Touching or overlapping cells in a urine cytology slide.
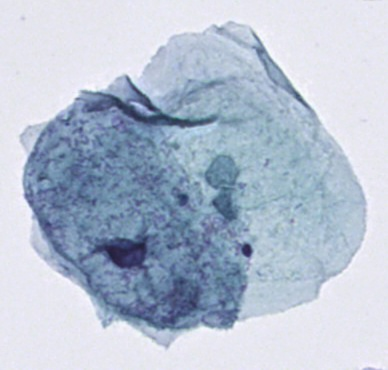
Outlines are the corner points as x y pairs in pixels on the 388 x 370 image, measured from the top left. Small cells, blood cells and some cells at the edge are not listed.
1. Superficial squamous epithelial cell: [245 25 224 23 201 33 180 33 155 54 138 85 128 75 122 75 104 91 83 91 69 108 34 130 29 159 24 167 24 193 34 211 32 245 46 263 90 291 104 325 110 325 118 319 128 321 130 318 126 313 115 310 111 302 103 301 93 290 97 272 103 268 108 270 110 281 121 285 137 303 157 316 173 321 190 321 194 327 203 325 224 331 235 324 236 319 279 313 314 301 323 282 344 271 360 247 366 233 366 201 362 187 334 139 320 125 312 107 296 93 278 65 270 59 257 34]
2. Superficial squamous epithelial cell: [20 132 19 144 30 163 30 189 36 213 55 250 97 294 120 309 159 347 164 347 178 333 193 328 224 323 233 326 252 273 253 236 248 214 233 194 204 169 160 110 128 87 109 84 95 88 53 115 26 126]
Cells identified: 2 superficial squamous cells.